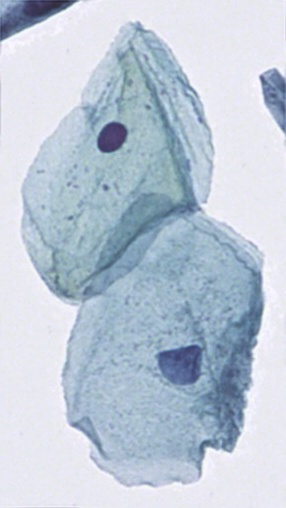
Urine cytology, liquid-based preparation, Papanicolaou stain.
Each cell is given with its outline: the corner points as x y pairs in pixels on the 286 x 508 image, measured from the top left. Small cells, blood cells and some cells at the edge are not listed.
- [139 22 128 22 119 31 111 50 89 78 80 107 67 115 59 128 43 142 21 190 21 238 33 266 49 290 69 304 81 304 104 292 111 283 133 270 159 230 174 219 195 212 208 198 211 188 213 144 203 104 168 45]: superficial squamous epithelial cell
- [143 194 134 200 114 230 79 303 75 326 67 342 65 366 61 375 67 404 67 421 92 442 91 458 95 464 122 485 166 486 175 482 191 484 198 481 201 476 205 451 208 448 232 451 243 431 249 402 247 397 251 388 253 353 265 307 261 276 265 258 254 243 224 223 211 219 195 204 178 202 161 194]: superficial squamous epithelial cell
Cells identified: 2 superficial squamous cells.